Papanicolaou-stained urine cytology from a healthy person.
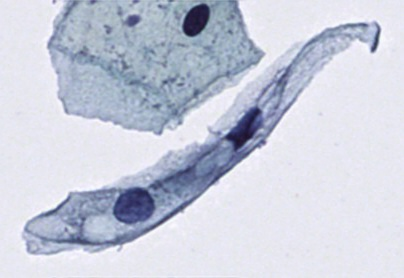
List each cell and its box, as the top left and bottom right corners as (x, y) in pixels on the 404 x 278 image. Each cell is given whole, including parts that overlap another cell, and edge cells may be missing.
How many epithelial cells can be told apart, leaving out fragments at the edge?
Cells identified: 3 superficial squamous cells.
Superficial squamous cells: (48, 1), (264, 135); (152, 21), (382, 201); (24, 137), (243, 255)